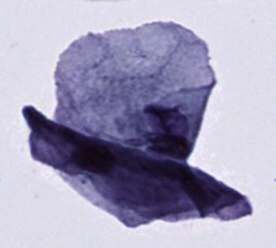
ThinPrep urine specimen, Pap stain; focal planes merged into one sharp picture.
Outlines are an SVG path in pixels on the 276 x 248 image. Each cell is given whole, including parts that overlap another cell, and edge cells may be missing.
Superficial squamous epithelial cell at d="M68 45L59 56L55 72L58 89L55 123L62 137L107 166L160 180H196L197 175L191 170L188 157L195 148L212 90L217 85L216 74L210 66L206 42L193 32L166 20L138 28L88 31L82 38Z"
Superficial squamous epithelial cell at d="M22 108L30 132L28 150L32 160L49 166L71 191L100 208L125 228L148 224L153 220L213 218L225 222L254 212L240 191L224 185L207 172L183 162L160 160L144 150L78 132L48 119L37 108Z"
In this view: 2 superficial squamous cells.